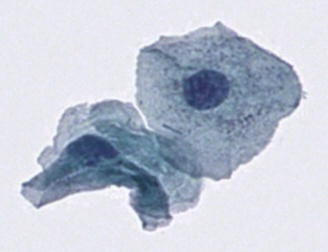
Urine cytology, liquid-based preparation, Papanicolaou stain.
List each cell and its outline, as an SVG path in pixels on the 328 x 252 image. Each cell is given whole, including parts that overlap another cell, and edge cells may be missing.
- d="M217 22L182 36L160 37L154 44L141 49L136 60L134 100L153 130L160 150L178 170L209 180H226L238 166L252 160L268 146L279 122L292 114L299 105L302 84L296 71L287 62Z": superficial squamous epithelial cell
- d="M62 114L53 143L40 152L38 163L42 166L41 173L22 186V196L30 203L44 206L77 192L123 186L132 191L130 205L141 220L142 228L147 232H155L168 226L174 216L193 209L197 204L204 186L198 156L186 138L166 130H148L133 106L120 100L77 104Z": superficial squamous epithelial cell
Cells identified: 2 superficial squamous cells.